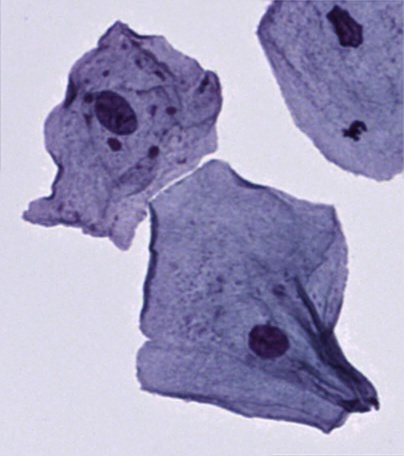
Touching or overlapping cells in a urine cytology slide.
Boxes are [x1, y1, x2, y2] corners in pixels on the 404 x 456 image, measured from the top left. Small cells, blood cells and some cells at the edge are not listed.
Superficial squamous cells: [22, 22, 222, 250]; [136, 158, 378, 432]
In this view: 2 superficial squamous cells.